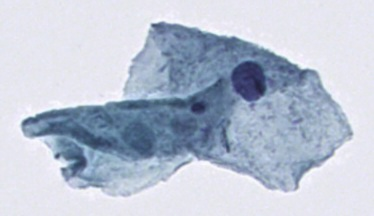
Papanicolaou-stained urine cytology from a healthy person.
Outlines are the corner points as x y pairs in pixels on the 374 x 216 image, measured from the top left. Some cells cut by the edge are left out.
- [129 67 125 88 128 102 154 113 170 133 199 160 247 174 270 190 295 192 305 172 328 161 335 150 353 135 345 112 325 92 315 71 298 68 257 44 207 34 188 26 157 22 149 28 147 42]: superficial squamous cell
- [223 119 217 114 201 112 183 100 158 98 49 110 27 118 21 128 26 136 39 136 47 143 61 167 64 181 79 190 98 188 109 196 129 198 171 178 197 155 205 131 211 126 219 126]: superficial squamous cell
Cells identified: 2 superficial squamous cells.